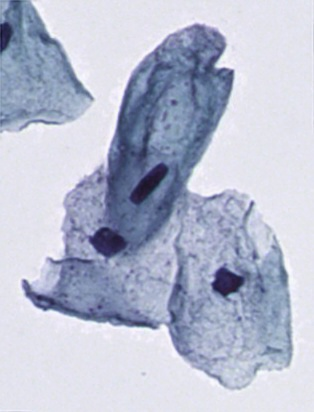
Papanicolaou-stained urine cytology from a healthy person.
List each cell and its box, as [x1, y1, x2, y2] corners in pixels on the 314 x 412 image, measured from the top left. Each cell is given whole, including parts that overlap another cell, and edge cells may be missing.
Superficial squamous cells: [105, 24, 235, 256]; [21, 166, 189, 328]; [167, 190, 293, 390]
3 superficial squamous cells.